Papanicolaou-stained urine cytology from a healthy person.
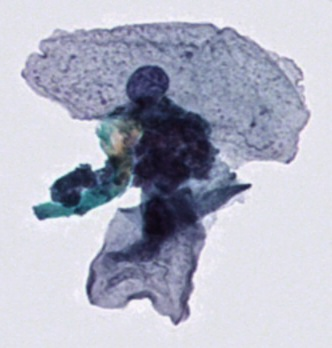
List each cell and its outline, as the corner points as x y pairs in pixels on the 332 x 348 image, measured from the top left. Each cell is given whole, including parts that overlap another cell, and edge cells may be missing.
Superficial squamous epithelial cell at [24 64 22 77 38 96 64 106 73 118 100 120 124 130 142 128 166 144 206 142 212 144 233 167 259 160 285 164 292 161 298 152 300 133 310 119 302 89 304 72 292 60 266 50 234 28 218 28 209 22 148 22 126 24 116 28 70 32 57 30 43 39]
Superficial squamous epithelial cell at [185 191 170 196 147 192 140 205 122 206 107 228 102 249 92 260 88 271 86 292 93 305 102 308 124 308 138 298 146 298 161 315 176 326 190 318 190 296 194 288 198 260 206 241 206 227]
In this view: 2 superficial squamous cells.